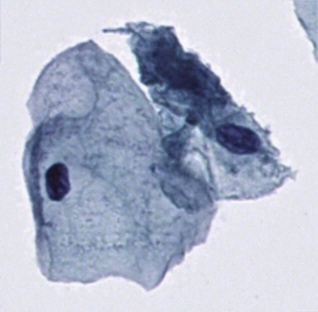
Urine cytology, liquid-based preparation, Papanicolaou stain.
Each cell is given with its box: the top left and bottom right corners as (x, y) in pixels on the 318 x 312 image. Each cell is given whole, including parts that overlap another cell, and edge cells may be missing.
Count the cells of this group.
Cells identified: 2 superficial squamous cells.
- (125, 22), (295, 208): superficial squamous epithelial cell
- (23, 41), (217, 290): superficial squamous epithelial cell